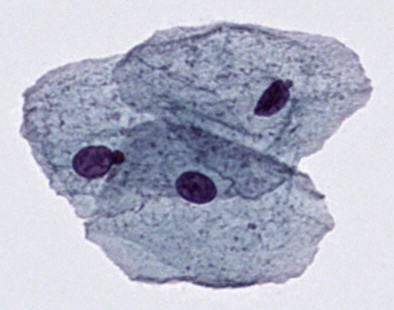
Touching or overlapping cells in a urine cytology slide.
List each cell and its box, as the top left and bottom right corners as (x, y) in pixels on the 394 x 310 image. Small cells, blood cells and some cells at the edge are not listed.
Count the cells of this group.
Cells identified: 3 superficial squamous cells.
Superficial squamous cells: (113, 21), (373, 197); (19, 54), (171, 221); (83, 115), (335, 289)